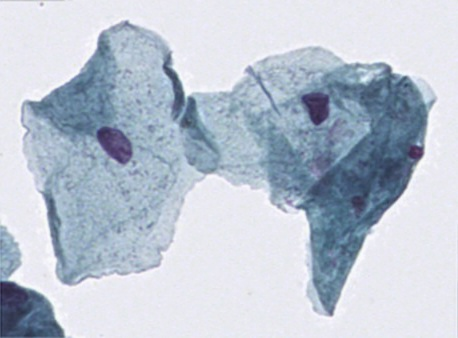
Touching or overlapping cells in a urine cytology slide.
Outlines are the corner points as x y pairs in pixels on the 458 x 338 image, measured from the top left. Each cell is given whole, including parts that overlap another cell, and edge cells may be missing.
1. Superficial squamous epithelial cell: [317 47 287 50 259 59 240 73 228 93 206 90 192 93 185 100 180 117 182 150 187 162 197 171 221 178 232 187 250 186 278 208 295 215 336 205 368 191 387 164 384 118 352 62 347 57]
2. Superficial squamous epithelial cell: [390 61 347 63 329 69 323 74 323 79 330 88 366 118 363 138 355 148 315 179 302 202 314 296 332 314 340 291 364 242 376 228 384 210 416 175 427 151 434 99 420 77]
3. Superficial squamous epithelial cell: [139 22 122 21 99 30 91 44 84 69 72 81 21 103 21 124 24 129 22 151 28 172 35 179 37 191 44 196 48 206 47 220 58 254 59 279 69 286 78 285 94 274 108 275 119 271 140 275 159 267 165 249 176 232 187 199 198 185 213 174 221 159 220 151 213 140 199 127 198 111 178 80 167 43 151 26]
3 superficial squamous cells.